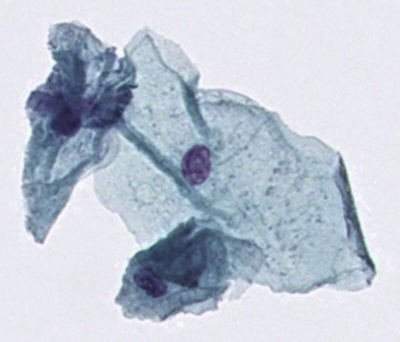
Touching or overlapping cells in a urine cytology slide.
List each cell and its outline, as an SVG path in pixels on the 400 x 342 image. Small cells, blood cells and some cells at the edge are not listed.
Superficial squamous cell at d="M76 21L58 23L50 29L48 49L54 57V68L46 82L32 91L26 99V115L32 134L26 147L22 194L26 204V229L38 243H44L77 182L95 169L108 165L115 157L120 146L116 132L118 123L132 99L136 83V67L126 57H120L91 30Z"
Superficial squamous cell at d="M127 42L125 57L129 62L128 74L94 139L95 190L100 206L126 220L140 241L144 257L157 274L182 283L196 292L217 287L234 276H241L254 285L262 284L268 292L274 294H307L324 284L361 291L373 282L375 270L356 215L347 166L342 155L318 137L295 134L281 113L261 105L251 96L239 91L198 89L201 82L199 72L177 43L148 29L140 30Z"
Superficial squamous cell at d="M259 247L246 239L225 233L208 220L187 217L160 241L134 254L114 303L122 308L126 320L153 324L176 319L184 313L203 315L215 311L221 301L239 299L248 289L260 265L262 254Z"
Cells identified: 3 superficial squamous cells.